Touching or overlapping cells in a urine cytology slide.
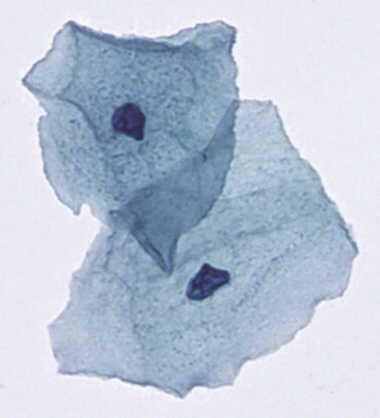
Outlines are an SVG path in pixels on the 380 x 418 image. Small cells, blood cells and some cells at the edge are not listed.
1. Superficial squamous cell: d="M71 21L59 30L51 49L24 78L25 87L35 94L44 108V114L38 122L44 173L62 203L74 211L88 207L105 224L130 232L148 255L168 267L179 236L202 221L224 188L236 149L234 125L240 103L236 86L238 71L232 59L236 31L232 26L216 21L196 25L169 37H115L92 31Z"
2. Superficial squamous cell: d="M272 102L266 99H245L237 104L199 154L168 178L142 190L105 221L102 230L92 241L84 263L70 279V298L65 309L48 327L53 355L62 373L101 379H122L135 385L155 387L174 397H186L196 387H227L236 381L246 361L270 355L286 345L309 323L319 302L336 299L345 293L350 281L352 261L358 253L354 236L342 219L338 207L326 195L314 168L302 159L286 135L280 114Z"
Cells identified: 2 superficial squamous cells.